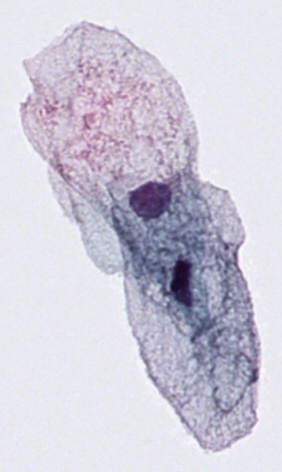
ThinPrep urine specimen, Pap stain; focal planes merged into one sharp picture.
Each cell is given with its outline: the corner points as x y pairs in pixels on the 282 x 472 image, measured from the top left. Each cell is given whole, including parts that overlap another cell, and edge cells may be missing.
Superficial squamous epithelial cell at [71 25 53 44 25 62 33 90 21 107 24 132 36 152 47 162 51 189 64 213 78 226 85 250 98 268 109 274 149 276 162 280 191 280 199 272 209 252 211 223 203 194 203 182 197 178 195 171 199 154 199 134 178 81 154 57 128 41 121 32 91 22]
Superficial squamous epithelial cell at [189 168 169 179 141 184 115 202 111 220 123 250 123 287 127 319 139 345 145 371 165 400 172 405 181 424 199 442 199 446 216 452 245 437 257 424 261 340 253 316 247 280 237 262 239 248 245 240 245 228 241 224 241 218 227 191 203 181 195 169]
2 superficial squamous cells.